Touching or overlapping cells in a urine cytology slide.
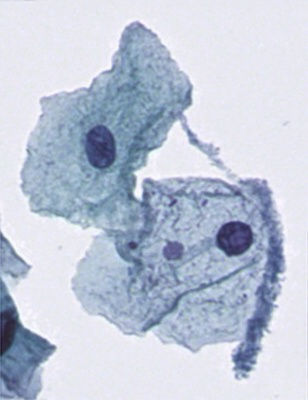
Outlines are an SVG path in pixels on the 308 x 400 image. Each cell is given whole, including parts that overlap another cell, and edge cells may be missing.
Superficial squamous epithelial cell at d="M143 23L134 22L127 25L122 33L119 48L112 58L111 69L96 77L90 86L44 96L40 101L41 116L26 144V160L20 172L21 190L34 214L62 218L85 228L97 226L107 230H122L127 215L136 207V175L146 166L149 153L163 142L172 122L184 114L192 102V86L164 44Z"
Superficial squamous epithelial cell at d="M148 178L142 186V197L127 225L100 235L90 244L87 253L78 262L72 280L75 296L86 312L110 320L124 334L140 336L153 331L162 343L178 344L195 352L207 344L236 342L238 345L232 355L234 375L242 380L256 364L276 308L281 276L286 269L284 229L272 192L264 180L257 178Z"
2 superficial squamous cells.